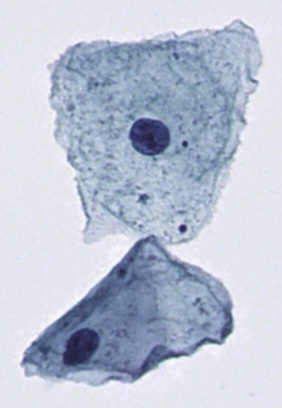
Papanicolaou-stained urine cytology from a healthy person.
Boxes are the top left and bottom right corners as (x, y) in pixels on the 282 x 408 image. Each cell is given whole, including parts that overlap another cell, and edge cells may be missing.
Superficial squamous cells: (49, 20), (263, 244); (21, 238), (233, 386)
Cells identified: 2 superficial squamous cells.